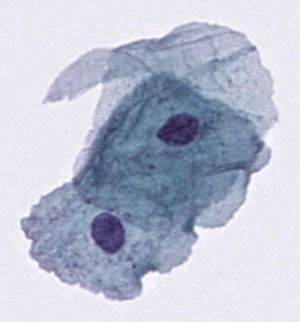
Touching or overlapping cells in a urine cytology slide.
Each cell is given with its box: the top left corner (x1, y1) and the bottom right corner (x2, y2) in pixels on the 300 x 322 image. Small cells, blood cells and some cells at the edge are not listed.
Superficial squamous cells: x1=73, y1=23, x2=279, y2=232; x1=20, y1=74, x2=259, y2=301
In this view: 2 superficial squamous cells.